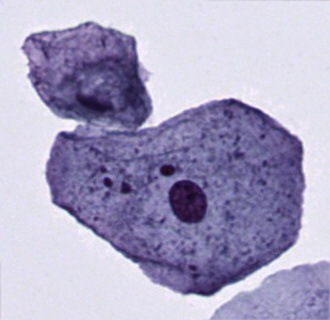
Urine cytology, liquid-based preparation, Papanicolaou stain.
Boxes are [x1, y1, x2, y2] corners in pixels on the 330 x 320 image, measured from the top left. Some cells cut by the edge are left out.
1. Superficial squamous epithelial cell: [23, 22, 153, 132]
2. Superficial squamous epithelial cell: [45, 98, 305, 296]
In this view: 2 superficial squamous cells.